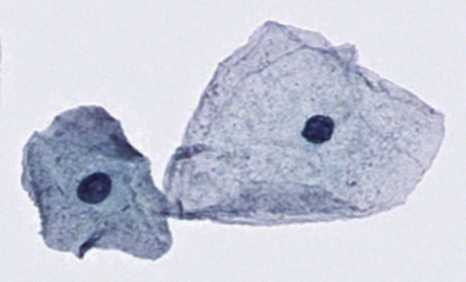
ThinPrep urine specimen, Pap stain; focal planes merged into one sharp picture.
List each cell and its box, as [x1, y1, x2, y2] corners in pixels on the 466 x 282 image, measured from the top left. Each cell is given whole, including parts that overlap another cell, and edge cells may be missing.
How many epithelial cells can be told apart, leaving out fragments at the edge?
Cells identified: 2 superficial squamous cells.
Superficial squamous epithelial cell at [161, 21, 445, 227]
Superficial squamous epithelial cell at [21, 105, 173, 259]